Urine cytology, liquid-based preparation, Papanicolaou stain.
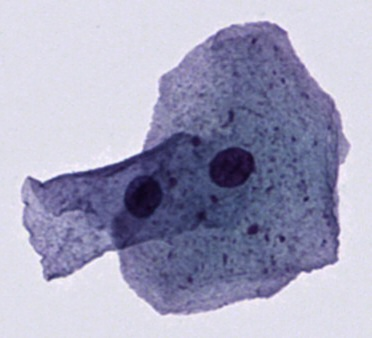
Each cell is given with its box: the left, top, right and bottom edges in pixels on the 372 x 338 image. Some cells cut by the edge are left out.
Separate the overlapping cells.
Cells identified: 2 superficial squamous cells.
Superficial squamous cells: left=112, top=21, right=350, bottom=315; left=22, top=135, right=246, bottom=281